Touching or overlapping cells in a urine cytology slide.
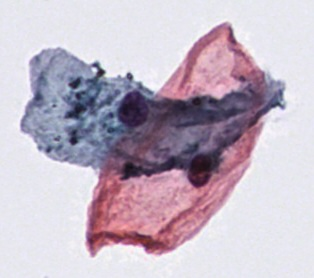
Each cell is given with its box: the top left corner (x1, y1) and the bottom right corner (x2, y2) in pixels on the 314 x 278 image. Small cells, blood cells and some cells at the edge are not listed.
Superficial squamous cells: x1=21, y1=49, x2=287, y2=179; x1=86, y1=21, x2=268, y2=258
2 superficial squamous cells.